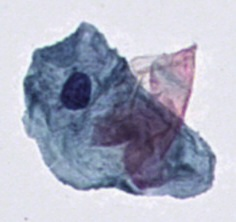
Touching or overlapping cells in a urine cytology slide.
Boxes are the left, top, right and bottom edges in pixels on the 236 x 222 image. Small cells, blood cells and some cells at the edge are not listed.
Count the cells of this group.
2 superficial squamous cells.
Superficial squamous cells: left=94, top=44, right=200, bottom=189; left=23, top=21, right=218, bottom=198